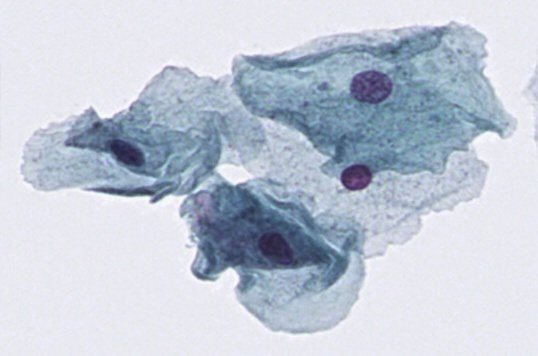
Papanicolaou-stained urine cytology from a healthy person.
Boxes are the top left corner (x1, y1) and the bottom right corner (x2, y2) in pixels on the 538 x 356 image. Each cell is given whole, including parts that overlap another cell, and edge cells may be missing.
Superficial squamous cells: x1=231, y1=22, x2=517, y2=174; x1=22, y1=66, x2=264, y2=202; x1=200, y1=62, x2=488, y2=257; x1=179, y1=176, x2=365, y2=334
4 superficial squamous cells.